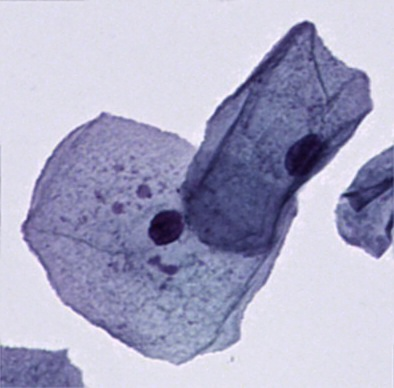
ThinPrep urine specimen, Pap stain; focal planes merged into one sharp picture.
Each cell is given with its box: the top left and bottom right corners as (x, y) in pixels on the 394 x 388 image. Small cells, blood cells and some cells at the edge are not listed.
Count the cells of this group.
2 superficial squamous cells.
- (181, 22), (373, 256): superficial squamous cell
- (21, 112), (297, 364): superficial squamous cell